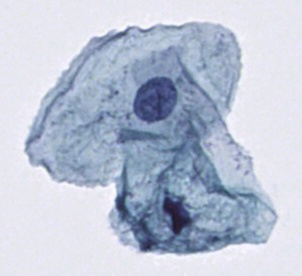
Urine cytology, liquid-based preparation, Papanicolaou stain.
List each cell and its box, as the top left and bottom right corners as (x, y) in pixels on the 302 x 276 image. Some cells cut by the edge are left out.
Superficial squamous cells: (25, 22), (241, 188); (109, 48), (277, 256)
In this view: 2 superficial squamous cells.